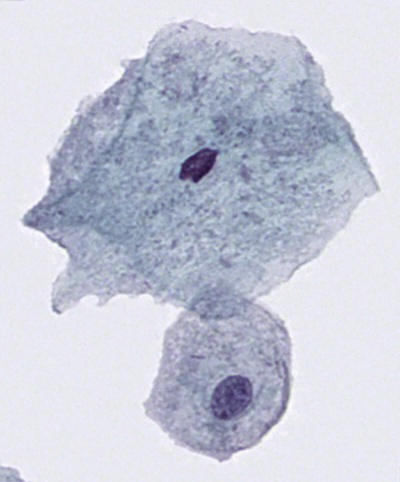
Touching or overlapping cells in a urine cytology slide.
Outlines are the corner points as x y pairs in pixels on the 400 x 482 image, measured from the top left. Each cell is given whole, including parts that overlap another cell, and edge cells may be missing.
- [297 38 268 31 249 33 244 29 215 29 197 21 172 23 162 27 152 37 146 55 127 63 124 75 111 88 97 97 83 99 71 125 48 158 48 191 40 203 22 218 26 226 38 229 64 247 70 256 67 267 52 288 54 311 63 313 88 295 105 301 116 293 148 293 157 302 184 307 209 321 225 319 244 303 265 296 288 281 300 265 318 257 328 241 345 227 356 205 363 198 378 192 378 182 356 143 351 125 332 108 332 96 324 81 322 67]: superficial squamous epithelial cell
- [215 287 199 294 167 329 158 376 144 407 146 415 158 423 174 442 188 450 226 461 236 451 250 449 261 442 288 408 292 392 292 341 280 317 266 306 244 299 226 287]: superficial squamous epithelial cell
2 superficial squamous cells.